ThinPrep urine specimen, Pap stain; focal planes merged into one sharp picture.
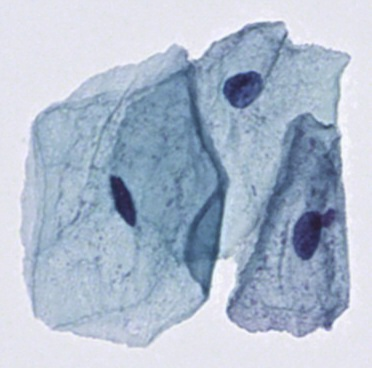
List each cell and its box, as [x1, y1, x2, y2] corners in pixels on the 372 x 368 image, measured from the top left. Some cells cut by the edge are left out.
Superficial squamous cells: [108, 23, 351, 262]; [20, 44, 228, 348]; [226, 114, 350, 338]
3 superficial squamous cells.